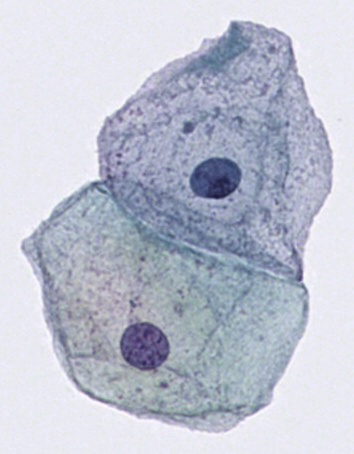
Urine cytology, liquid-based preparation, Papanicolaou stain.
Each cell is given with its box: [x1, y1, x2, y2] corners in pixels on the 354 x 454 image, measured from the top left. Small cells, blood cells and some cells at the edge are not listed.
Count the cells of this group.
Cells identified: 2 superficial squamous cells.
1. Superficial squamous epithelial cell: [97, 21, 333, 281]
2. Superficial squamous epithelial cell: [20, 180, 310, 433]